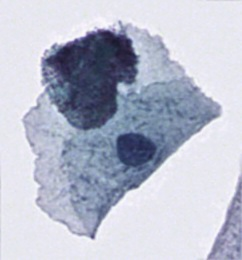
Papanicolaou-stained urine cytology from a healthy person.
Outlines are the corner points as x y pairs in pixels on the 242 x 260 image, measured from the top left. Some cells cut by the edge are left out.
Superficial squamous epithelial cell at [160 37 149 34 138 26 123 24 115 28 94 30 79 40 53 44 41 60 41 78 45 85 45 94 68 123 86 132 103 127 112 118 119 106 119 86 133 91 151 104 169 104 175 97 178 85 186 76 184 70 173 62]
Superficial squamous epithelial cell at [196 83 183 76 120 93 117 84 109 78 91 74 78 80 63 80 45 87 23 120 27 142 35 154 33 173 39 186 37 204 42 211 76 235 93 238 108 211 127 191 147 180 184 141 221 115 220 106 207 98]
Cells identified: 2 superficial squamous cells.